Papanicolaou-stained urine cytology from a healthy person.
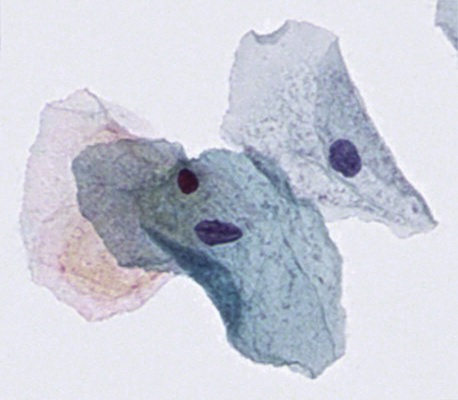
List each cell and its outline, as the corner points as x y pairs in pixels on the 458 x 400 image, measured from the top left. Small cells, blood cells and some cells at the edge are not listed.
- [239 42 229 76 229 104 219 130 223 141 249 158 281 194 302 208 319 212 328 222 349 218 379 222 400 238 435 230 437 222 426 200 401 174 389 147 376 131 359 90 346 70 337 36 299 20 289 20 269 34 249 32]: superficial squamous epithelial cell
- [83 88 65 100 49 103 42 110 39 135 31 146 25 170 19 230 27 250 31 278 49 289 61 302 75 308 85 319 91 322 104 322 113 316 136 311 161 290 171 274 182 270 185 242 201 227 207 216 207 209 201 197 199 173 186 159 181 145 162 138 131 136 122 123 119 112 91 90]: superficial squamous epithelial cell
- [77 158 75 173 79 183 81 208 107 250 118 262 134 268 183 272 200 284 217 306 225 322 229 344 251 362 283 366 305 378 317 378 329 364 340 359 345 351 345 310 341 304 341 252 330 238 321 212 310 202 294 194 288 177 276 161 251 148 213 148 193 160 184 156 165 164 161 161 162 142 141 138 125 138 121 142 87 150]: superficial squamous epithelial cell
In this view: 3 superficial squamous cells.